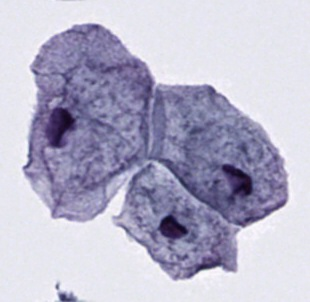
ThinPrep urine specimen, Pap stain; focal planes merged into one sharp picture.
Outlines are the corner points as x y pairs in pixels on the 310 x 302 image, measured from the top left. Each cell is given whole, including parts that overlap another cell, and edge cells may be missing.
1. Superficial squamous epithelial cell: [100 25 78 27 50 40 30 66 30 71 37 77 28 138 28 164 22 169 32 189 45 205 50 219 93 221 141 167 161 158 166 128 165 108 151 70 109 29]
2. Superficial squamous epithelial cell: [156 86 149 111 149 155 154 161 163 163 192 196 223 215 235 227 248 227 287 204 289 181 285 161 260 124 234 108 219 91 207 83]
3. Superficial squamous epithelial cell: [131 175 125 201 115 221 132 240 147 249 149 256 175 281 187 281 199 272 213 267 230 273 236 271 239 223 233 214 235 195 226 178 187 163 171 163 152 157]
3 superficial squamous cells.